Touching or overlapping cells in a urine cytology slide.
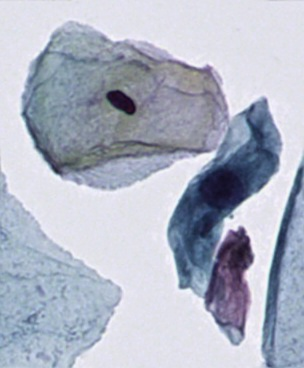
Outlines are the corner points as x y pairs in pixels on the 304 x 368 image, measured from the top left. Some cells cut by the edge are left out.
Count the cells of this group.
3 superficial squamous cells.
- [28 68 21 107 26 129 36 150 52 170 65 180 100 190 119 190 170 166 176 159 216 152 230 130 228 102 220 74 210 66 190 66 146 42 112 42 86 24 67 22 55 31 43 52]: superficial squamous cell
- [265 98 258 99 232 118 216 157 194 176 169 220 168 242 176 258 178 282 182 288 206 296 213 285 216 267 214 256 225 218 264 187 279 168 282 138 274 126]: superficial squamous cell
- [244 223 232 226 217 246 207 269 203 291 204 307 228 338 238 346 243 342 250 300 243 274 255 264]: superficial squamous cell